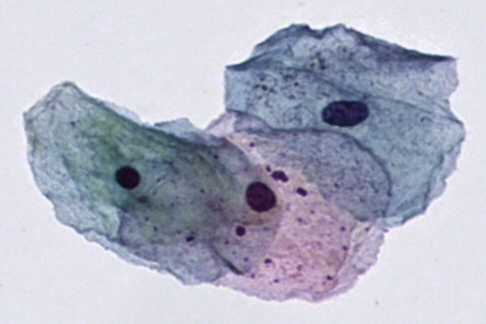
Papanicolaou-stained urine cytology from a healthy person.
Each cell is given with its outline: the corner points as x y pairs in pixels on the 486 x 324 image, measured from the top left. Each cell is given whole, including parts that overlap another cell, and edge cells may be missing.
1. Superficial squamous epithelial cell: [225 68 223 102 236 128 249 136 269 161 298 170 331 204 360 220 374 222 386 228 403 226 423 213 444 192 445 182 457 166 459 151 465 138 465 127 455 118 449 106 449 97 457 87 457 62 449 56 424 54 402 48 341 24 321 30 314 30 307 24 287 26 257 45 248 60]
2. Superficial squamous epithelial cell: [25 112 23 126 27 136 27 158 39 190 52 202 58 220 76 229 91 242 112 250 127 262 171 274 185 284 215 284 242 261 257 260 263 256 277 225 277 214 271 212 263 218 252 205 241 175 242 159 234 147 197 130 185 118 147 126 131 111 87 96 71 82 55 85]
3. Superficial squamous epithelial cell: [216 117 201 134 201 152 198 158 181 166 182 173 197 190 194 229 198 242 215 262 210 282 269 302 324 302 352 289 360 275 375 264 385 232 397 225 391 177 378 155 353 133 336 126 276 128 242 112 227 112]
Cells identified: 3 superficial squamous cells.